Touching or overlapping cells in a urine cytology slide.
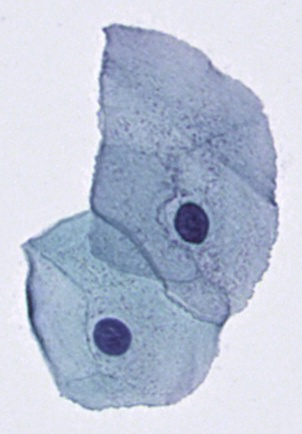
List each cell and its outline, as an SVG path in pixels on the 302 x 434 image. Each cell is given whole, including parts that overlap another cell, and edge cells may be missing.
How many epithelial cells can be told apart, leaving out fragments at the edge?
Cells identified: 2 superficial squamous cells.
Superficial squamous cell at d="M109 24L105 27V49L99 72L97 125L101 142L93 167L89 205L95 220L91 245L95 255L110 267L125 275L154 277L193 317L222 325L231 314L244 310L250 301L254 288L269 267L272 247L277 240V161L263 105L251 89L215 69L203 51L179 38L121 23Z"
Superficial squamous cell at d="M24 242L23 255L29 267L25 282L27 318L33 337L63 397L89 411L135 405L154 407L173 405L201 385L219 353L221 329L230 309L220 288L194 266L185 251L173 245L152 247L126 227L93 213H81L63 219Z"